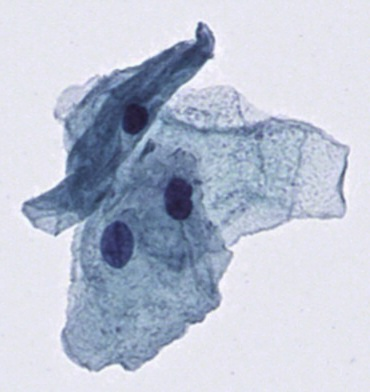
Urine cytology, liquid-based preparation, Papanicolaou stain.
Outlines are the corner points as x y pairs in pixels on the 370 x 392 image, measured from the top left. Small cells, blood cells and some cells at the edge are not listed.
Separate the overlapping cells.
Cells identified: 3 superficial squamous cells.
- [205 23 195 27 194 39 177 42 143 63 128 68 111 67 103 74 89 76 81 85 69 85 63 91 54 108 53 117 64 127 63 141 67 150 66 175 52 189 21 205 20 210 33 228 56 236 99 210 113 187 118 169 147 136 168 100 178 89 189 84 207 61 214 57 216 38]: superficial squamous cell
- [68 161 70 190 81 218 88 222 115 224 129 245 146 256 174 267 177 272 187 270 203 256 223 254 249 233 262 232 292 220 335 224 342 219 346 209 342 198 342 180 348 147 334 141 305 118 279 118 260 111 229 85 195 90 169 79 142 72 135 73 108 98 97 121 79 141]: superficial squamous cell
- [186 147 149 139 130 149 99 153 76 173 75 200 78 207 78 224 73 250 75 268 67 291 66 323 59 332 59 339 65 354 85 373 97 374 116 364 127 371 142 367 154 359 159 349 185 337 190 326 201 324 222 305 219 287 234 253 223 246 218 227 209 219 202 201 203 184 195 158]: superficial squamous cell